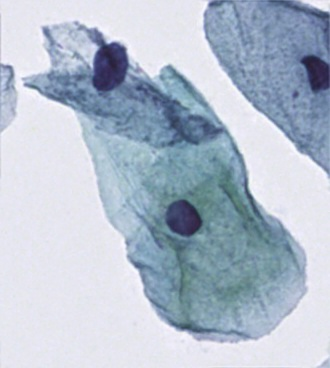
Urine cytology, liquid-based preparation, Papanicolaou stain.
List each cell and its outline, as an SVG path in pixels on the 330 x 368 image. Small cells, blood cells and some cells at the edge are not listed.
Superficial squamous cell at d="M209 3L203 18L205 37L211 51L236 89L267 116L298 151L326 168L329 164L328 12L323 7L298 0H217Z"
Superficial squamous cell at d="M42 27L43 45L49 55L50 71L43 75L24 78L23 83L82 116L96 130L156 148L212 141L222 131L213 122L192 114L189 108L182 107L176 100L164 95L122 45L115 40L103 38L92 24H45Z"
Superficial squamous cell at d="M56 70L55 74L80 119L83 139L91 153L92 167L100 185L106 216L113 228L125 235L129 262L141 272L145 299L158 318L167 327L182 330L196 340L233 344L266 337L280 327L289 313L306 297L309 274L307 255L288 227L275 214L263 209L251 196L249 169L235 148L231 133L211 103L180 70L170 64L163 67L157 76L142 77L131 70L101 63H87L71 69Z"
In this view: 3 superficial squamous cells.